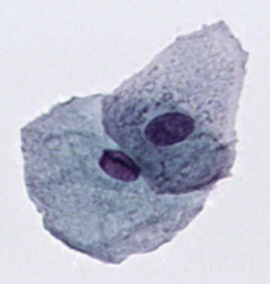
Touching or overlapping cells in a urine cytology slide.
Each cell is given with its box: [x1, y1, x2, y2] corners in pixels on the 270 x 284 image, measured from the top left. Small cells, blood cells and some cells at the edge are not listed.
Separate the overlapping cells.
Cells identified: 2 superficial squamous cells.
Superficial squamous cells: [101, 22, 248, 194]; [21, 94, 215, 264]